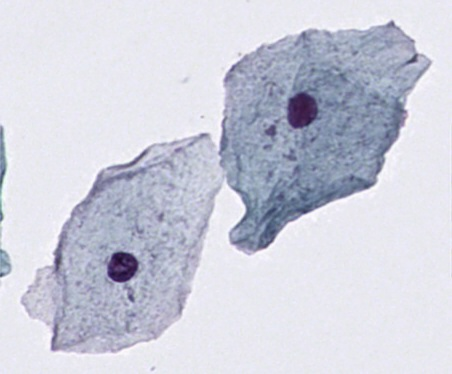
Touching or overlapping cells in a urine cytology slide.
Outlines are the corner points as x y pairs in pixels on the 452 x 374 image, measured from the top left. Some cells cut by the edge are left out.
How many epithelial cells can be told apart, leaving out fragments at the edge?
Cells identified: 2 superficial squamous cells.
1. Superficial squamous epithelial cell: [398 25 388 23 368 31 344 29 329 32 308 29 261 46 226 73 222 137 218 151 226 183 242 198 246 207 246 213 228 234 233 246 244 253 256 253 271 244 283 226 296 217 330 201 366 191 375 185 384 166 386 151 394 145 408 119 408 93 432 63 417 51 413 41]
2. Superficial squamous epithelial cell: [209 135 199 133 151 145 136 160 126 165 107 167 98 174 89 193 75 206 58 237 53 263 36 271 34 280 22 297 22 306 27 314 47 324 52 332 50 342 54 351 116 353 136 343 155 341 178 321 192 289 210 215 224 181 216 146]